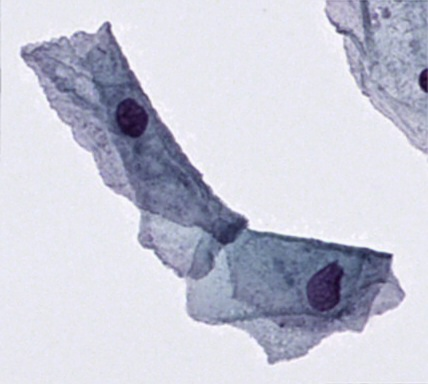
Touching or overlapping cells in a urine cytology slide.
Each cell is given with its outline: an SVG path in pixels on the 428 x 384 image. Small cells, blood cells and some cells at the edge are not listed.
1. Superficial squamous epithelial cell: d="M23 46L24 63L35 73L51 108L68 125L74 140L95 159L103 182L137 206V240L142 247L153 252L160 263L174 275L190 279L209 275L214 269V262L220 250L246 233L249 219L215 195L214 188L205 183V174L186 156L154 109L145 89L134 77L124 51L113 36L111 24L104 23L95 33L81 30Z"
2. Superficial squamous epithelial cell: d="M185 291L186 312L190 320L206 326H231L250 334L263 347L268 363L272 366L307 356L333 333L363 331L370 321L396 310L407 300L404 283L395 269L394 256L390 252L318 238L252 232L224 220L213 221L202 227L201 242L187 274Z"
In this view: 2 superficial squamous cells.